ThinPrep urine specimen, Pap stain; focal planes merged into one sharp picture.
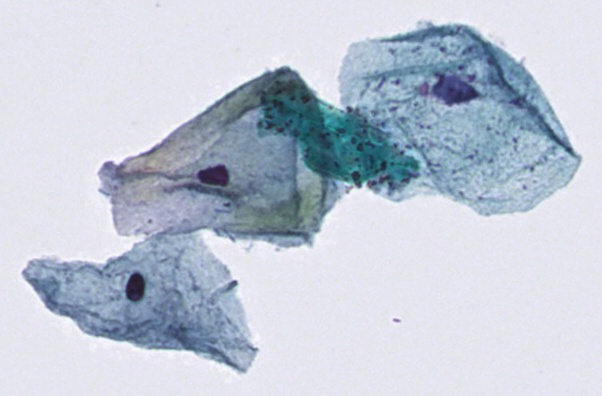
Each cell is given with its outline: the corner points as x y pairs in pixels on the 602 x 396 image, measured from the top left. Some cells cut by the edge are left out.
- [347 50 339 71 339 102 346 138 345 168 381 196 388 197 374 188 376 181 395 161 410 157 418 164 423 181 408 187 406 194 440 194 471 206 482 216 524 212 568 183 583 162 581 155 570 144 561 122 533 76 507 52 489 44 475 28 457 22 441 26 423 23 399 36 361 40]: superficial squamous epithelial cell
- [401 151 367 115 359 110 331 106 319 99 298 73 287 66 281 66 243 84 219 100 206 113 171 132 151 151 119 164 105 162 99 170 99 187 111 203 113 228 123 236 152 238 161 234 189 234 199 230 211 230 219 236 241 242 262 240 280 248 296 248 311 245 329 210 351 188 365 186 372 177 386 169]: superficial squamous epithelial cell
- [21 274 51 311 75 321 90 336 131 342 146 350 188 350 207 360 220 362 240 374 248 372 258 350 250 336 247 316 237 298 235 278 227 266 213 256 200 235 193 231 166 230 151 235 104 266 93 262 46 257 29 262]: superficial squamous epithelial cell
3 superficial squamous cells.